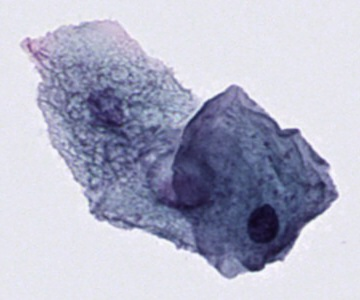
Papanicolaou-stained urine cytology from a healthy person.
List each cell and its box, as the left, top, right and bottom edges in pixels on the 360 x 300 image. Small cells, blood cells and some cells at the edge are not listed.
Superficial squamous epithelial cell at left=20, top=17, right=204, bottom=214
Superficial squamous epithelial cell at left=91, top=106, right=213, bottom=265
Superficial squamous epithelial cell at left=172, top=84, right=338, bottom=278
3 superficial squamous cells.